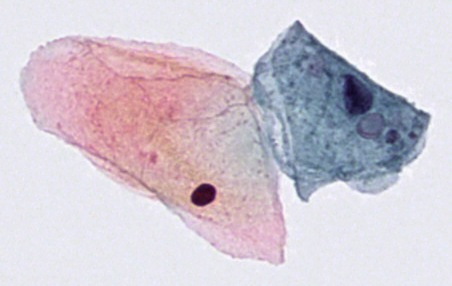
Touching or overlapping cells in a urine cytology slide.
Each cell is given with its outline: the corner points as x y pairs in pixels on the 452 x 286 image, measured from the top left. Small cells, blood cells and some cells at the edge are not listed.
- [294 21 276 37 274 44 254 65 250 86 254 103 262 114 275 161 293 181 298 199 308 201 318 190 334 181 344 181 361 193 378 193 390 188 397 181 402 167 414 159 424 146 430 115 416 109 404 97 374 82 346 59 323 46 300 21]: superficial squamous epithelial cell
- [35 50 20 73 20 90 39 129 52 133 82 152 98 171 122 187 156 199 179 214 190 229 222 253 233 257 263 259 275 265 283 264 286 230 280 201 278 125 260 103 254 79 238 65 193 47 175 43 144 43 116 37 75 35 55 39]: superficial squamous epithelial cell
2 superficial squamous cells.